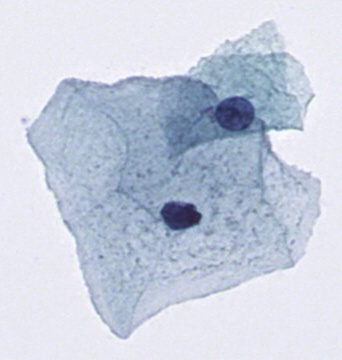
Touching or overlapping cells in a urine cytology slide.
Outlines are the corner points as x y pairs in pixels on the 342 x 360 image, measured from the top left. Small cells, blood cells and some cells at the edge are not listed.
- [276 23 267 22 247 36 222 44 215 54 197 62 188 76 166 87 161 105 161 121 165 137 175 151 182 152 222 138 241 138 265 134 269 130 303 128 305 110 313 99 313 92 304 68 286 51]: superficial squamous cell
- [185 76 153 78 127 75 108 85 96 84 83 78 62 79 57 83 52 98 25 132 26 140 37 160 46 169 47 188 57 200 61 218 75 239 81 276 95 315 117 340 129 342 152 314 168 306 223 292 295 265 304 256 314 226 321 218 321 180 311 171 286 162 273 152 267 140 268 123 255 114 227 107 210 88]: superficial squamous cell
2 superficial squamous cells.